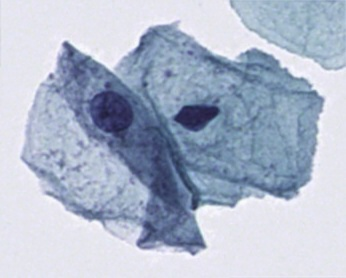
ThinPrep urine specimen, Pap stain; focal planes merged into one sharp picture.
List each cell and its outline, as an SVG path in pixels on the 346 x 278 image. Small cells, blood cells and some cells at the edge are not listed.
- d="M145 29L133 49L114 70L105 95L106 114L110 120L109 141L115 151L127 161L130 170L174 205L184 209L204 205L228 209L241 199L265 197L269 193L288 197L297 195L298 189L310 180L313 155L316 151L318 116L324 101L316 96L311 84L304 79L293 78L288 68H280L277 58L265 55L259 49L240 52L232 60L216 56L204 49L200 42L178 30L179 20L168 26Z": superficial squamous cell
- d="M65 42L59 51L55 73L37 89L25 127L21 159L38 177L43 192L59 200L75 215L99 221L115 236L127 239L141 249H169L195 255L201 253L205 242L191 213L195 207V199L177 169L173 137L161 113L147 99L129 90L102 64Z": superficial squamous cell
In this view: 2 superficial squamous cells.